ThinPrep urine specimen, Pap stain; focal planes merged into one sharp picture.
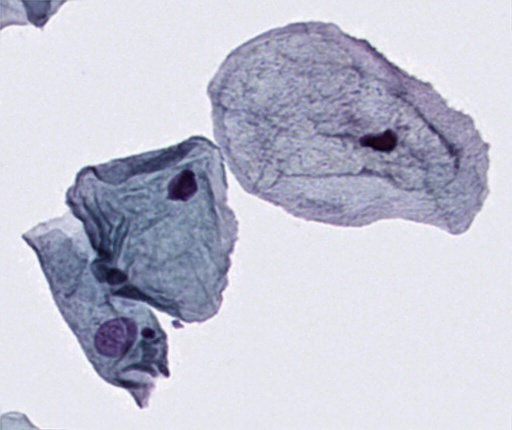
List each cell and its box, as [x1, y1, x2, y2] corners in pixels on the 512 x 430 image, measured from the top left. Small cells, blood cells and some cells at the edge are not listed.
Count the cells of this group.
In this view: 3 superficial squamous cells.
1. Superficial squamous epithelial cell: [208, 21, 490, 235]
2. Superficial squamous epithelial cell: [66, 135, 238, 323]
3. Superficial squamous epithelial cell: [22, 215, 170, 407]